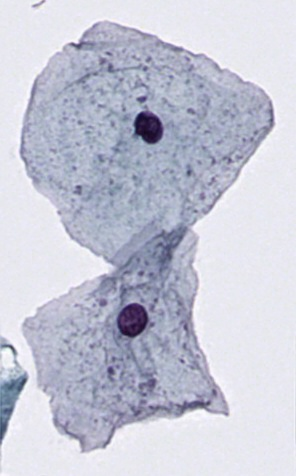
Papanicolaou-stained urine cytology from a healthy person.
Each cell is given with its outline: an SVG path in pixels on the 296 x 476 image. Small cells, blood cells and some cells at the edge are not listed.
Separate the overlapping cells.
In this view: 2 superficial squamous cells.
- d="M103 20L90 26L77 42H70L59 49L34 80L22 123L20 154L33 184L40 193L53 201L72 240L102 256L118 270L153 271L164 263L191 226L208 213L218 198L235 183L242 166L273 130L276 119L270 96L260 86L243 81L234 72L224 70L207 56L190 54L179 46L166 44L136 28Z": superficial squamous epithelial cell
- d="M190 228L142 232L118 252L114 262L116 267L113 270L46 302L22 322V334L34 355L36 384L50 398L54 426L62 435L75 439L84 451L91 452L105 447L115 432L127 424L160 418H178L198 410L218 416H228L230 413L222 390L208 370L206 356L196 337L192 310L198 292V276L194 271L198 238Z": superficial squamous epithelial cell